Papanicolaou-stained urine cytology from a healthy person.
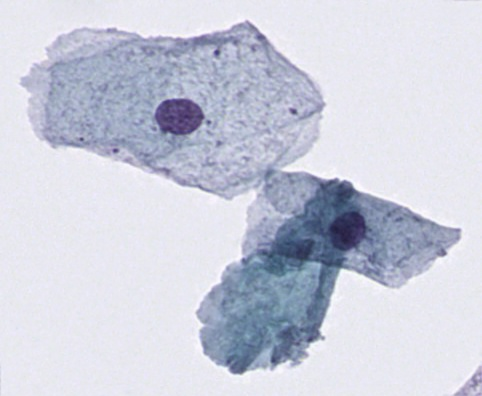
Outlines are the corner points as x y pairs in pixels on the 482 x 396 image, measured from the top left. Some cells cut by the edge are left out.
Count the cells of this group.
3 superficial squamous cells.
Superficial squamous epithelial cell at [325 102 316 82 278 53 270 41 247 20 238 22 225 31 191 38 143 38 114 28 78 28 57 38 47 50 47 62 35 65 21 81 29 92 27 112 33 130 38 137 53 147 89 150 105 158 163 176 175 184 201 188 229 200 251 191 273 171 295 162 311 150 319 138 319 125]
Superficial squamous epithelial cell at [241 258 255 261 311 260 320 266 349 271 374 285 391 284 401 289 421 270 443 260 448 249 459 240 464 228 435 223 409 205 386 194 341 179 302 176 283 168 273 168 266 171 261 186 252 198 240 244]
Superficial squamous epithelial cell at [314 215 305 214 294 218 285 225 272 247 229 264 221 274 219 284 200 304 197 317 201 322 199 338 203 352 219 366 235 374 244 374 249 370 271 370 283 364 300 364 305 360 312 343 320 338 321 325 329 308 333 286 341 266 341 253]